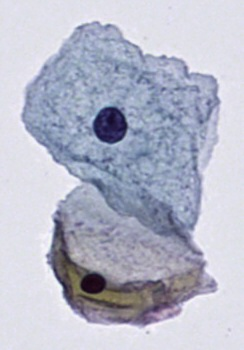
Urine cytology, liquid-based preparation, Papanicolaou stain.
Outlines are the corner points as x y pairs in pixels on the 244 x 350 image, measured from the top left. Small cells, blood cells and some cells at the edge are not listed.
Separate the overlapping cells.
In this view: 2 superficial squamous cells.
1. Superficial squamous epithelial cell: [85 23 50 57 42 71 28 85 24 94 22 121 33 138 44 145 56 161 80 180 94 185 116 213 136 218 159 235 188 235 198 221 202 173 218 141 218 83 212 75 190 71 180 58 142 53 136 45 125 39 115 25 105 25 97 21]
2. Superficial squamous epithelial cell: [52 216 54 235 51 249 46 256 48 265 62 285 71 307 90 323 149 327 178 317 185 302 196 295 215 292 218 287 206 273 206 258 189 230 178 221 165 202 136 183 86 181 65 196]